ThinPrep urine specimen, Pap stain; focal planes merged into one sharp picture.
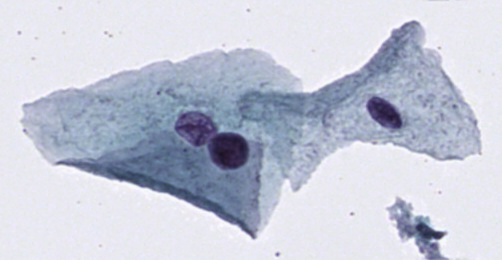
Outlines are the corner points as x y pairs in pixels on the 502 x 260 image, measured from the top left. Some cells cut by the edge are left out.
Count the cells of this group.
In this view: 2 superficial squamous cells.
- [419 22 407 22 395 30 361 70 339 78 321 90 309 94 281 96 264 104 261 117 273 138 273 154 284 166 290 189 295 192 301 190 323 158 353 142 393 144 439 160 461 160 481 151 481 132 477 118 446 74 441 54 425 46 425 30]: superficial squamous cell
- [303 93 299 78 265 52 251 48 238 48 229 52 213 50 191 56 182 62 163 60 139 70 119 72 87 87 57 90 24 105 21 125 23 132 31 138 43 158 53 165 70 166 110 180 129 182 135 186 173 194 197 208 215 212 255 238 268 224 279 202 281 188 293 166 295 141 303 116]: superficial squamous cell